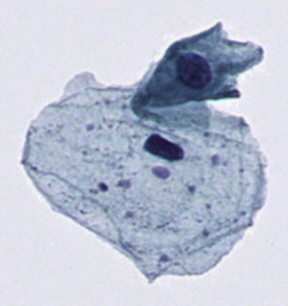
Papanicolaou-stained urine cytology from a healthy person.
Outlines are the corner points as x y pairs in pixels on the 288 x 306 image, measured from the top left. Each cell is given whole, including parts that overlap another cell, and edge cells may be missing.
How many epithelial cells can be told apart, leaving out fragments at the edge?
2 superficial squamous cells.
Superficial squamous cell at [262 48 256 43 228 39 220 23 196 35 180 39 168 47 159 62 146 71 144 79 136 85 136 110 142 116 165 127 196 129 200 122 192 109 207 101 236 99 240 94 236 87 236 77 261 61 264 55]
Superficial squamous cell at [69 80 59 100 42 109 30 123 26 133 22 166 51 208 74 219 129 258 149 281 163 275 200 275 210 271 241 240 266 202 267 161 247 123 236 115 214 111 204 101 185 99 164 103 142 85 100 85 89 71]